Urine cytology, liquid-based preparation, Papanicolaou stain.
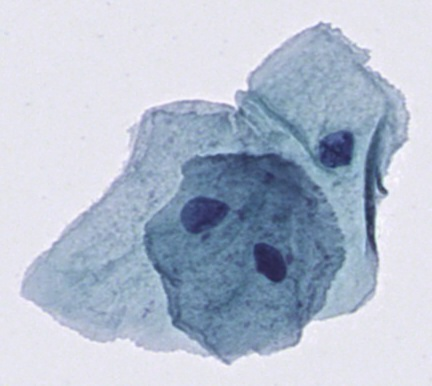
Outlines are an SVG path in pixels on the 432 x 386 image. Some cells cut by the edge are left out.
- d="M322 21L298 33L251 71V88L240 89L236 93L239 106L234 111L240 138L245 142V150L220 174L218 183L222 189L223 205L214 219L199 226V232L202 237L209 238L212 249L219 254L231 258L238 265L261 272L271 280L284 283L294 303L304 313L317 317H344L360 313L372 299L381 280L378 210L388 200L386 187L391 166L398 151L408 140L410 116L403 92L377 70L367 69L364 66V62L372 57L370 52L354 45L341 30L331 29L328 22Z": superficial squamous epithelial cell
- d="M145 111L138 116V124L127 132L129 145L123 169L91 205L62 229L53 244L33 259L22 276L20 294L47 312L62 327L90 342L111 343L118 339H127L141 352L162 354L181 351L202 359L252 356L264 346L286 338L302 325L300 308L295 299L294 281L287 276V271L296 261L289 240L295 214L316 205V196L301 183L302 167L275 154L264 138L240 120L229 105L224 107L212 102L184 101Z": superficial squamous epithelial cell
- d="M273 155H229L194 162L188 167L180 191L172 203L152 221L146 231L145 255L162 280L173 325L197 341L203 352L224 363H232L248 353L269 355L295 346L304 327L321 316L330 284L344 259V242L338 223L318 186L301 167Z": superficial squamous epithelial cell
3 superficial squamous cells.